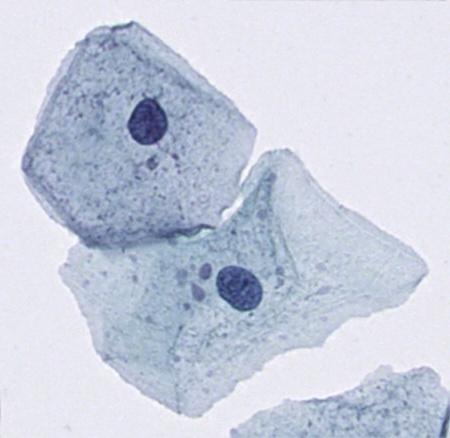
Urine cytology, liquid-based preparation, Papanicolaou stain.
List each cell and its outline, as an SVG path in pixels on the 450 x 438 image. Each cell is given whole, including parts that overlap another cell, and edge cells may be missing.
1. Superficial squamous epithelial cell: d="M134 21L112 27H97L70 50L49 83L37 127L21 159V171L25 175V181L47 215L76 234L83 244L99 251H128L173 237L193 235L217 226L225 210L239 197L242 173L251 159L257 136L255 127L224 94L213 88L205 77L173 49Z"
2. Superficial squamous epithelial cell: d="M425 261L406 244L383 233L359 213L336 202L319 187L297 155L288 149L268 151L256 160L245 181L244 198L238 209L222 224L213 227H181L169 233L103 231L72 248L59 273L74 293L83 316L87 319L98 356L127 383L161 405L181 415L201 417L219 399L227 397L237 383L255 375L271 357L289 349L318 347L343 322L353 317H366L377 311L398 307L406 302L429 273Z"
Cells identified: 2 superficial squamous cells.